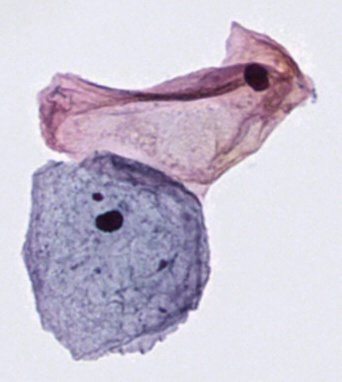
ThinPrep urine specimen, Pap stain; focal planes merged into one sharp picture.
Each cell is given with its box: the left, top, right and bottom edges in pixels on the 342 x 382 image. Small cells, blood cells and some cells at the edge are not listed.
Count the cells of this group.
Cells identified: 2 superficial squamous cells.
- left=37, top=23, right=315, bottom=201: superficial squamous epithelial cell
- left=21, top=153, right=211, bottom=361: superficial squamous epithelial cell